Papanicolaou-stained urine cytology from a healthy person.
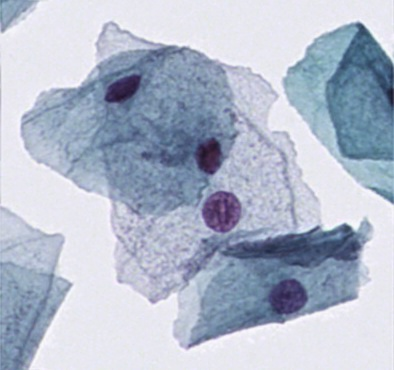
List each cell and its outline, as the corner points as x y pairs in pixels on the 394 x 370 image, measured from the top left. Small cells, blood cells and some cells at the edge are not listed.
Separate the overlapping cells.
3 superficial squamous cells.
1. Superficial squamous cell: [109 23 103 27 97 41 99 61 84 83 75 89 58 88 43 91 34 107 21 119 21 136 35 161 49 166 85 191 100 193 141 215 160 215 179 205 198 200 229 153 239 126 229 73 226 66 211 61 203 53 189 47 169 47 139 41 121 30 116 23]
2. Superficial squamous cell: [187 50 181 53 162 53 150 69 143 85 115 107 101 134 105 195 111 203 111 227 115 233 115 275 118 282 131 286 145 299 154 303 185 290 194 279 224 257 286 259 300 252 321 230 321 207 317 197 303 180 292 139 284 131 270 131 267 128 269 109 275 101 273 87 249 68 241 65 223 65 201 55 192 55]
3. Superficial squamous cell: [373 226 368 221 357 229 341 225 329 231 317 229 261 241 232 242 218 260 198 273 180 291 179 316 173 326 176 340 184 349 191 349 203 341 249 327 286 323 357 299 360 289 369 281 369 271 363 263 363 247 373 237]